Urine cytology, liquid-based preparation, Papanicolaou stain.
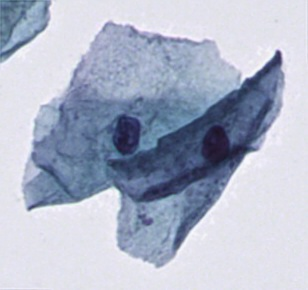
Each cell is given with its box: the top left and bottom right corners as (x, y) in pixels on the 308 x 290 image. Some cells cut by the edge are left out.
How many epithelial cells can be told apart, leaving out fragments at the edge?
2 superficial squamous cells.
1. Superficial squamous cell: (22, 21), (242, 209)
2. Superficial squamous cell: (110, 53), (284, 267)